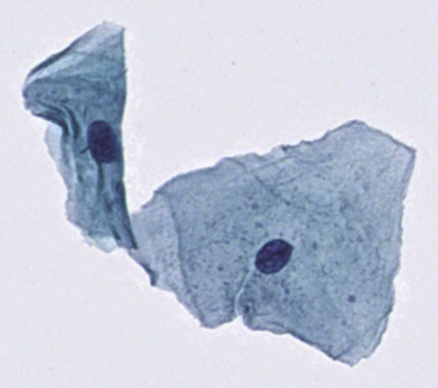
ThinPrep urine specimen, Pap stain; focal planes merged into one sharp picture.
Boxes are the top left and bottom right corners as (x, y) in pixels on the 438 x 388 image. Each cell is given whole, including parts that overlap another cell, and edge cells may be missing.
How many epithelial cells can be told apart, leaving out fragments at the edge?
2 superficial squamous cells.
- (21, 22), (131, 252): superficial squamous cell
- (126, 120), (416, 366): superficial squamous cell